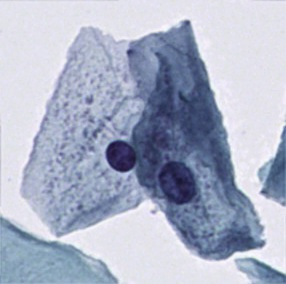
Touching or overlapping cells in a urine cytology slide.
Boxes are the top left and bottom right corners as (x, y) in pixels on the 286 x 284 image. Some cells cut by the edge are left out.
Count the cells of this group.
2 superficial squamous cells.
Superficial squamous cells: (19, 20), (209, 236); (131, 21), (265, 260)